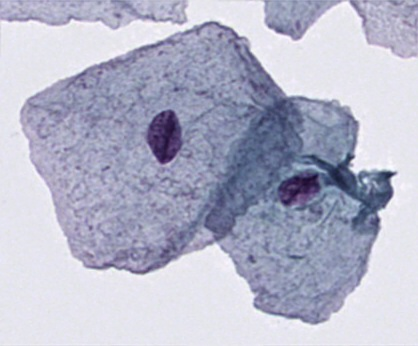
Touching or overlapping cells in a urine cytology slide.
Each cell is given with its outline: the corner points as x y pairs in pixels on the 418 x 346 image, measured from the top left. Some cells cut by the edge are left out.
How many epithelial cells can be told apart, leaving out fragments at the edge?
2 superficial squamous cells.
1. Superficial squamous epithelial cell: [217 21 206 21 160 42 144 45 115 59 97 63 78 75 53 83 51 87 26 100 21 107 19 121 21 129 29 139 31 163 50 187 57 219 69 241 69 251 75 259 90 269 122 269 132 273 150 273 178 257 199 251 221 240 229 233 240 214 264 198 297 159 301 149 297 107 283 95 279 85 261 67 248 40]
2. Superficial squamous epithelial cell: [291 97 260 114 238 140 217 183 209 211 205 215 205 223 213 239 230 257 236 272 249 284 253 293 253 305 263 313 319 325 338 312 346 297 367 273 371 249 381 227 377 213 393 196 393 175 385 169 365 171 358 175 350 169 359 125 347 107 331 99]